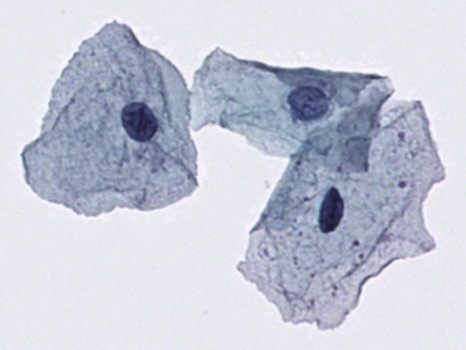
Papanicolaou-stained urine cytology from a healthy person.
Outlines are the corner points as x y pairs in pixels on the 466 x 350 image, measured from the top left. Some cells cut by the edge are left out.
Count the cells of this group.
In this view: 3 superficial squamous cells.
1. Superficial squamous epithelial cell: [193 78 189 95 190 128 201 129 207 125 225 127 241 134 251 145 267 155 302 161 318 169 338 167 346 171 359 171 364 165 367 147 377 129 379 110 394 92 389 78 372 73 335 73 307 67 283 69 257 61 237 59 223 49 211 53]
2. Superficial squamous epithelial cell: [123 23 107 23 102 30 81 43 53 87 40 136 21 153 25 181 44 200 65 205 88 217 96 217 120 207 144 211 161 209 191 195 197 187 197 150 189 134 191 122 187 83 172 62 154 50 143 47 133 31]
3. Superficial squamous epithelial cell: [419 99 402 101 376 93 369 94 345 111 333 124 312 135 290 157 280 182 249 233 245 257 237 267 245 279 257 286 276 305 285 322 313 323 323 331 331 331 340 326 357 307 367 280 399 259 419 257 435 249 435 239 425 225 423 205 432 186 444 180 445 171 439 159 437 145 431 137 425 106]